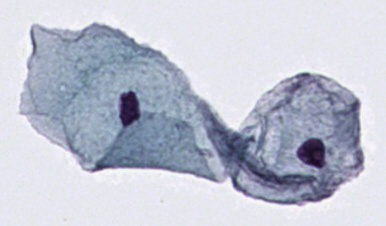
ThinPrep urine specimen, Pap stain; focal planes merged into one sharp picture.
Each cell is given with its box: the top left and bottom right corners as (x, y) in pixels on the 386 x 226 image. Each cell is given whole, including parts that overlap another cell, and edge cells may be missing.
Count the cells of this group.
2 superficial squamous cells.
- (19, 23), (245, 183): superficial squamous epithelial cell
- (225, 73), (365, 205): superficial squamous epithelial cell